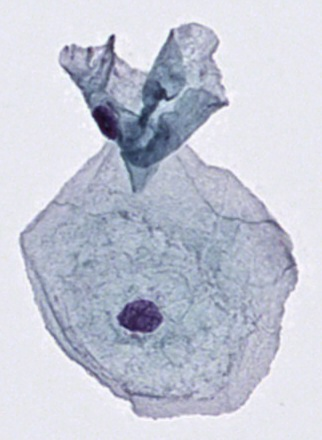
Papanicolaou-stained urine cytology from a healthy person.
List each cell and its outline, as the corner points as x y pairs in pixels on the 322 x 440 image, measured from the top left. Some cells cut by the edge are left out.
Superficial squamous epithelial cell at [197 22 183 24 170 32 139 90 141 109 136 115 120 114 111 104 97 107 93 111 105 136 118 142 121 155 136 186 141 186 151 170 163 158 179 149 211 114 227 106 220 70 213 60 219 39 212 30]
Superficial squamous epithelial cell at [105 144 29 222 19 237 35 303 45 322 45 328 71 360 85 368 114 395 128 400 134 412 143 417 172 418 187 414 214 416 232 412 244 404 266 376 278 350 285 300 299 279 289 234 272 219 260 199 245 188 236 175 225 168 203 164 193 150 183 144 169 150 127 152 117 145]
In this view: 2 superficial squamous cells.